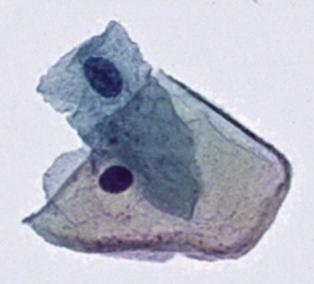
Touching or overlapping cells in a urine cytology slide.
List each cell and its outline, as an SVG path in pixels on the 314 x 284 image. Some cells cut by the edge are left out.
- d="M109 22L99 36L89 38L65 54L42 77L37 91L64 115L87 146L114 155L130 166L154 201L169 210H175V197L182 194L188 205H193L199 193V180L193 163L191 134L174 114L170 101L154 78L152 66L143 58L138 45L129 38L119 22Z": superficial squamous cell
- d="M42 177L43 191L52 211L67 221L78 222L168 206L184 195L191 181L192 170L189 164L175 157L86 147L70 149L58 157L44 171Z": superficial squamous cell
- d="M25 221V225L50 244L77 252L164 264L178 254L200 262L230 260L245 256L266 233L291 186L293 168L273 144L239 123L225 110L179 79L161 70H154L126 105L95 130L87 159L48 198L44 207Z": superficial squamous cell
Cells identified: 3 superficial squamous cells.